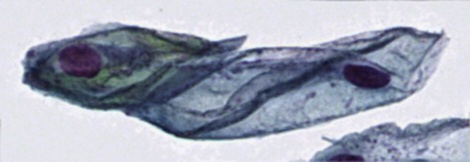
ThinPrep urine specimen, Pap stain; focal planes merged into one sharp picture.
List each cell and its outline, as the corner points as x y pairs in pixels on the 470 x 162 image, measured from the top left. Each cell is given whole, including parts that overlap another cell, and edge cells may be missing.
- [23 81 30 89 41 95 55 97 72 105 101 111 119 109 128 115 135 115 145 99 178 90 207 76 227 57 241 49 244 41 242 37 209 41 192 35 155 31 137 25 111 21 94 23 84 28 77 37 57 39 31 47 23 58]: superficial squamous epithelial cell
- [445 33 420 31 411 27 393 27 382 31 355 33 315 47 259 49 247 47 238 41 218 41 210 43 207 54 183 61 151 79 125 88 117 96 117 107 127 115 147 121 161 131 181 139 259 139 399 103 426 84 449 43]: superficial squamous epithelial cell
Cells identified: 2 superficial squamous cells.